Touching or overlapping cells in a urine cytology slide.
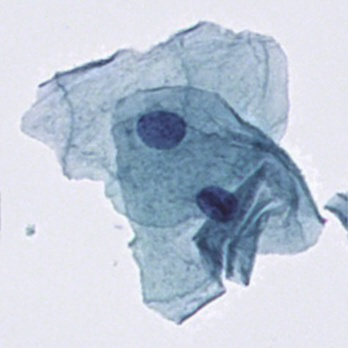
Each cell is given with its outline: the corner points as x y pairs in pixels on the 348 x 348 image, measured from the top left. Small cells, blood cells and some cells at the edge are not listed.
- [274 39 249 30 230 32 216 23 200 22 146 52 124 48 108 59 88 62 73 70 58 72 42 83 33 106 22 117 21 130 24 134 47 143 56 152 68 177 73 180 100 180 106 183 108 196 114 206 135 223 144 226 171 226 199 210 208 212 216 200 234 193 251 174 263 153 282 139 288 127 290 110 288 64]: superficial squamous epithelial cell
- [145 88 119 99 114 107 112 132 119 145 119 184 123 191 124 206 134 229 134 240 129 245 141 273 145 306 152 313 181 327 219 299 226 281 236 279 242 286 247 286 254 271 257 253 276 252 287 255 311 248 321 236 326 219 319 215 313 204 308 181 299 164 256 126 243 121 220 92 191 86]: superficial squamous epithelial cell
2 superficial squamous cells.